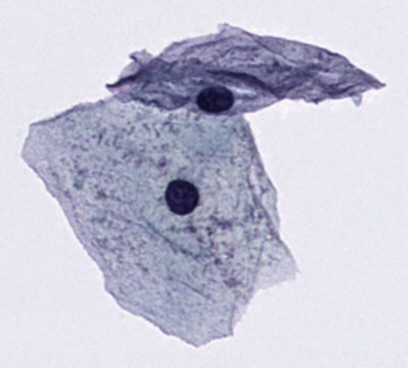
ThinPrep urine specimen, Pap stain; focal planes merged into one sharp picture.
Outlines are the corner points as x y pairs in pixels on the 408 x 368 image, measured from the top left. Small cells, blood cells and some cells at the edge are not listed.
Superficial squamous epithelial cell at [111 93 116 102 138 106 158 115 162 120 167 141 190 159 201 160 212 151 209 123 213 120 239 118 280 100 313 104 346 98 360 103 365 92 379 89 384 82 334 52 284 38 258 36 232 24 224 24 212 34 171 43 158 57 143 66 127 66 113 85]
Superficial squamous epithelial cell at [34 122 22 147 25 162 60 202 75 236 102 270 106 292 124 310 146 318 164 334 178 336 192 346 204 346 206 342 227 338 233 333 236 322 256 291 286 282 295 276 296 262 280 238 278 194 264 169 253 132 242 115 232 112 205 112 190 102 158 106 131 95 116 94 108 99 76 104 56 117]
Cells identified: 2 superficial squamous cells.